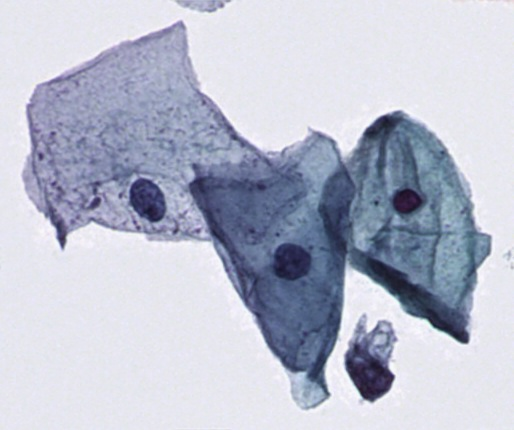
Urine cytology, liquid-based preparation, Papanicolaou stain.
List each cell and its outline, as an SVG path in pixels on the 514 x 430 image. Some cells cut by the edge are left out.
- d="M313 190L301 171L288 158L287 150L277 153L259 152L234 130L225 115L203 93L189 59L187 31L182 21L166 29L153 31L145 37L123 41L89 61L76 65L61 76L37 85L27 105L31 153L23 168V185L35 207L51 221L59 242L63 245L71 231L90 223L123 233H139L149 241L158 243H236L248 238L270 240L312 197Z": superficial squamous cell
- d="M391 111L366 128L356 148L343 160L323 188L321 219L325 233L352 269L365 274L398 299L405 312L429 321L461 343H469L477 269L491 252V237L478 229L471 187L438 136L402 111Z": superficial squamous cell
- d="M321 131H310L303 140L278 153L258 155L243 163L207 170L201 173L191 186V197L209 229L213 247L223 261L227 277L252 313L266 343L291 378V395L301 409L319 406L329 395L325 383V367L335 349L343 317L347 259L353 245L350 206L355 193V183L345 167L338 145L333 138Z": superficial squamous cell
In this view: 3 superficial squamous cells.